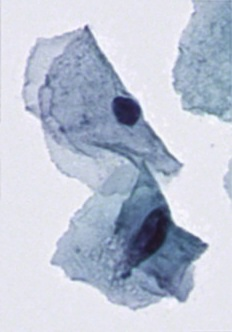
ThinPrep urine specimen, Pap stain; focal planes merged into one sharp picture.
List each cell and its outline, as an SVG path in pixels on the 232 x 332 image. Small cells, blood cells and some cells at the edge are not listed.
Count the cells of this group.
Cells identified: 2 superficial squamous cells.
Superficial squamous cell at d="M34 44L24 73L22 98L28 112L38 116L42 122L48 152L57 169L71 178H78L97 192L118 196L130 194L137 185L151 176L160 182L176 178L182 170V162L163 145L144 116L140 104L134 100L101 52L90 28H78L66 34L42 38Z"
Superficial squamous cell at d="M118 163L72 216L66 233L56 243L57 253L51 266L62 269L72 280L96 282L103 295L134 312L169 303L177 297L183 303L195 289L193 264L206 253L208 246L193 234L176 227L143 160Z"